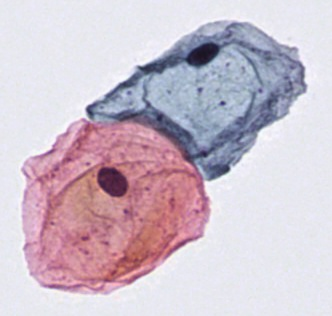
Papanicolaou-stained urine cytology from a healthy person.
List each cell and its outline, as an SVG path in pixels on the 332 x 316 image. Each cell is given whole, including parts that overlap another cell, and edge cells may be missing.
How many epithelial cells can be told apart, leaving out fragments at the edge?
2 superficial squamous cells.
Superficial squamous cell at d="M304 66L296 49L278 43L250 23L221 20L210 22L180 39L154 61L140 65L124 84L90 105L86 113L91 121L98 124H141L157 131L185 159L196 165L205 179L215 180L229 171L252 148L256 135L262 128L284 118L292 102L306 91Z"
Superficial squamous cell at d="M182 126L154 110H142L100 122L82 118L74 120L55 139L49 151L27 159L21 168L28 182L22 200V224L26 238L24 257L32 278L39 285L50 290L76 294H110L150 274L178 248L203 236L210 220L212 206L202 175L194 164L193 142Z"